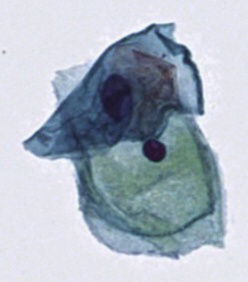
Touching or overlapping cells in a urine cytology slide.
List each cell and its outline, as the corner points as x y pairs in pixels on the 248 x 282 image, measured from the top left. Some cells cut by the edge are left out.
1. Superficial squamous epithelial cell: [175 26 172 23 156 23 144 31 124 37 107 48 91 70 83 74 61 98 47 124 24 143 25 147 43 159 77 157 84 153 104 151 126 139 145 141 154 138 173 115 202 115 202 79 190 50 174 40]
2. Superficial squamous epithelial cell: [74 123 68 154 76 170 78 203 86 225 95 238 124 255 150 255 168 259 180 259 206 245 224 246 228 225 228 203 218 158 192 115 171 109 150 97 132 97 119 103 101 105]
Cells identified: 2 superficial squamous cells.